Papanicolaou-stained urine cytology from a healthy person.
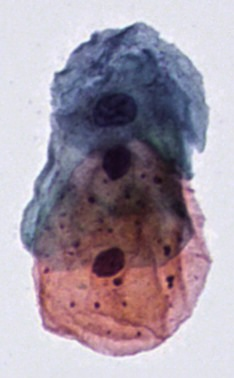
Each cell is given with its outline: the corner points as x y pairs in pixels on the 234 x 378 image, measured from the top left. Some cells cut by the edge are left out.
1. Superficial squamous epithelial cell: [96 32 91 41 75 49 65 68 54 77 51 86 51 124 54 129 88 153 102 153 122 143 136 141 153 157 181 176 191 177 191 155 205 146 209 108 200 73 179 49 159 37 145 23 133 23 125 29 104 29]
2. Superficial squamous epithelial cell: [89 85 77 92 69 102 55 107 52 111 53 131 49 138 47 161 35 182 35 193 21 219 21 240 39 260 55 269 72 269 88 265 99 273 117 273 125 269 157 266 173 256 179 247 167 217 178 202 182 187 193 173 191 154 164 118 135 91 113 83]
3. Superficial squamous epithelial cell: [118 141 107 151 90 153 78 162 55 199 43 211 25 245 35 258 31 275 37 309 45 331 61 338 73 339 101 355 132 357 157 348 191 317 207 283 211 254 203 235 205 215 197 204 188 200 185 185 172 173 156 171 145 166 129 141]
Cells identified: 3 superficial squamous cells.